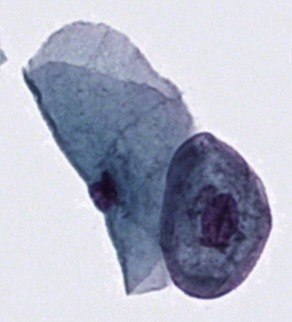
Touching or overlapping cells in a urine cytology slide.
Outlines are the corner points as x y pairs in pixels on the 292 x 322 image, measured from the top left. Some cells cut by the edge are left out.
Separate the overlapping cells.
2 superficial squamous cells.
1. Superficial squamous cell: [70 23 51 35 27 62 22 76 57 145 88 184 90 199 106 216 106 228 122 266 126 293 141 295 158 291 170 285 166 257 190 223 192 203 202 169 202 153 194 142 196 123 177 87 153 70 128 37 102 23]
2. Superficial squamous cell: [202 131 178 147 168 168 160 224 160 247 173 284 188 297 218 299 239 286 256 267 271 233 272 211 265 185 241 154 211 133]